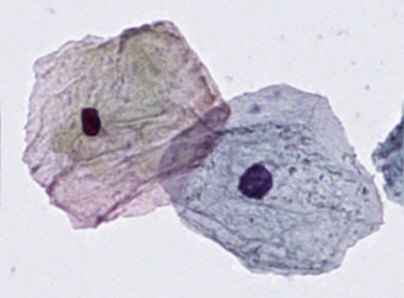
Urine cytology, liquid-based preparation, Papanicolaou stain.
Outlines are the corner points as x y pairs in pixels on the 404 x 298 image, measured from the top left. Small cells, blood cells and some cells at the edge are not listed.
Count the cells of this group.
In this view: 2 superficial squamous cells.
Superficial squamous cell at [170 21 157 21 130 28 111 39 86 35 77 41 64 43 58 51 34 63 36 83 28 103 28 119 24 129 26 148 22 159 31 178 46 192 53 205 68 213 71 224 77 229 94 229 118 217 139 217 154 209 172 205 185 179 205 162 230 124 230 107 221 99 210 71 198 59 177 26]
Superficial squamous cell at [169 142 160 157 160 183 170 196 179 217 188 229 212 240 254 273 321 275 341 265 348 247 374 233 384 219 382 199 371 172 357 158 343 124 333 114 327 99 318 93 298 91 290 85 269 85 254 93 240 95 228 103 218 104]